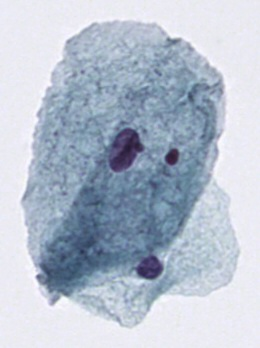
Urine cytology, liquid-based preparation, Papanicolaou stain.
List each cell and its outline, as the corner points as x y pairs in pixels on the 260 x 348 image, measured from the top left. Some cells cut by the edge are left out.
Superficial squamous cell at [158 24 98 22 88 26 65 44 64 58 53 70 52 82 38 112 38 123 32 140 30 174 22 200 28 226 28 252 38 270 38 286 52 302 90 282 122 274 142 260 166 252 192 214 194 204 212 183 212 172 218 159 218 138 224 130 226 117 224 82 220 72 210 66 187 41 170 37]
Superficial squamous cell at [210 179 197 174 156 168 144 162 132 162 110 170 93 181 83 191 62 226 59 261 50 274 41 276 40 279 44 296 50 302 61 296 70 296 94 315 123 328 135 328 148 316 155 301 166 294 206 296 226 286 236 272 240 250 230 221 230 200 223 189]
Cells identified: 2 superficial squamous cells.